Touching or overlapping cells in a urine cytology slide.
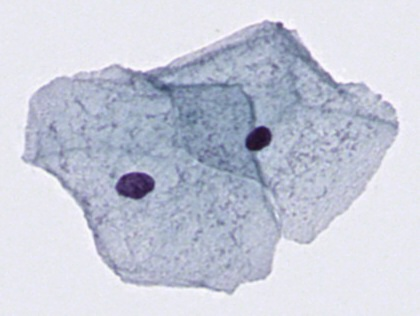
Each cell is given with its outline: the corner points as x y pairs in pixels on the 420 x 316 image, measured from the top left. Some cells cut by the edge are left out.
- [136 73 141 88 161 96 168 105 170 129 176 144 204 166 230 176 242 189 257 196 274 216 280 235 300 244 312 242 360 196 398 133 396 111 386 100 372 92 366 84 336 82 313 59 297 33 278 22 253 24 210 46 180 56 162 68]: superficial squamous cell
- [30 98 22 154 25 162 51 173 80 205 86 223 94 234 94 244 100 258 121 279 137 286 207 288 232 294 245 282 257 282 270 276 274 250 284 233 260 174 258 150 266 139 267 129 256 106 242 90 222 82 170 82 158 70 138 72 121 66 109 66 96 72 80 72 68 78 63 76 54 79]: superficial squamous cell
2 superficial squamous cells.